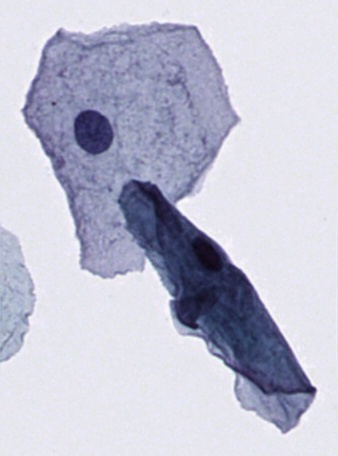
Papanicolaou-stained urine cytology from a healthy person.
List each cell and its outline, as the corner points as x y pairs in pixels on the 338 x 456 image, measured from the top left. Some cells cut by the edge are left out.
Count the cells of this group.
2 superficial squamous cells.
- [193 24 119 24 91 34 59 29 43 47 37 74 23 106 23 117 41 142 41 148 65 190 81 248 79 263 83 269 97 277 116 278 145 268 145 245 159 210 171 202 196 194 203 188 219 154 219 148 231 130 239 124 239 118 229 104 227 87 218 62 203 40 199 28]: superficial squamous epithelial cell
- [124 182 119 196 126 213 127 228 148 254 172 294 169 308 179 330 188 335 203 337 211 353 231 370 233 392 239 406 254 411 261 420 288 432 295 430 312 406 318 389 310 382 245 273 221 245 154 183 145 180]: superficial squamous epithelial cell